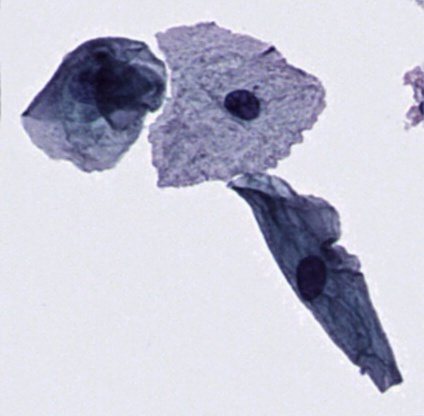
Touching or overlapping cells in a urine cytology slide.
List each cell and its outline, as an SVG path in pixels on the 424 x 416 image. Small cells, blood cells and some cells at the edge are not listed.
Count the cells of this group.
3 superficial squamous cells.
1. Superficial squamous cell: d="M319 79L291 65L274 46L254 37L234 34L212 22L164 30L158 38V44L168 62L170 99L160 118L148 130L152 164L157 170L161 187L192 186L206 180L224 182L240 174H257L272 170L302 140L304 132L316 124L318 116L324 112L326 93Z"
2. Superficial squamous cell: d="M138 40L94 38L67 53L51 80L22 112L20 118L26 134L42 152L54 160H66L85 172L109 170L121 161L129 147L141 136L146 116L160 109L166 94L164 64L149 47Z"
3. Superficial squamous cell: d="M235 177L230 184L231 188L251 206L278 268L300 302L322 324L350 362L367 373L378 389L386 392L402 383L392 347L370 300L360 262L340 244L342 223L338 211L324 199L298 194L291 185L274 175L243 174Z"